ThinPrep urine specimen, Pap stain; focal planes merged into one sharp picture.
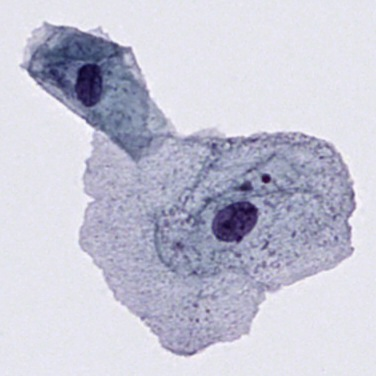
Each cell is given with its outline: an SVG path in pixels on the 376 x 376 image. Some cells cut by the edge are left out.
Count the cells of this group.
Cells identified: 2 superficial squamous cells.
1. Superficial squamous epithelial cell: d="M32 32L22 60L24 70L40 88L94 126L134 160H142L176 135L148 93V86L136 64L132 48L112 42L100 30L82 32L71 26L44 24Z"
2. Superficial squamous epithelial cell: d="M94 136L82 180L83 188L92 197L84 212L83 224L78 232V243L101 270L116 300L142 320L169 352L180 356H192L210 344L238 340L247 334L267 293L312 274L329 270L354 252L350 218L356 208V195L352 178L337 150L326 140L312 138L300 132H258L228 138L214 128L182 138L177 136L170 126H144L118 134H108L101 130Z"